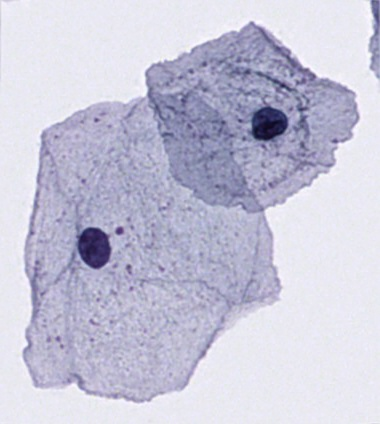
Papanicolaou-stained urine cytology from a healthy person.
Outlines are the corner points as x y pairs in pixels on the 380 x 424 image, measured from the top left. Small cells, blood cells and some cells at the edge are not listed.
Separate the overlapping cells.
Cells identified: 2 superficial squamous cells.
- [250 22 236 32 204 42 181 57 152 64 144 77 149 104 173 177 208 204 265 210 286 201 316 180 322 172 331 169 336 161 337 145 352 137 360 114 356 96 351 89 318 77 303 67 296 56 267 29]: superficial squamous epithelial cell
- [202 99 196 96 149 96 129 102 100 102 46 128 40 136 40 168 24 250 24 267 32 286 32 319 26 331 24 362 35 387 64 388 74 384 91 396 130 402 148 402 159 394 178 392 187 385 198 362 213 341 242 316 273 304 279 298 282 286 272 262 274 237 266 222 264 208 249 190 244 172 237 162 218 114]: superficial squamous epithelial cell